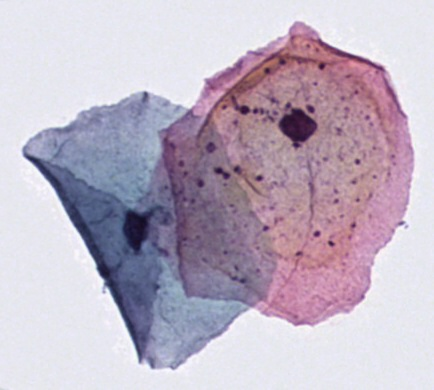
Urine cytology, liquid-based preparation, Papanicolaou stain.
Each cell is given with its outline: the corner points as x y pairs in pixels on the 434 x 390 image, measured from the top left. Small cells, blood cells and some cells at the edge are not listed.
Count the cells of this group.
In this view: 2 superficial squamous cells.
Superficial squamous epithelial cell at [295 22 283 39 254 52 244 53 231 68 204 79 201 95 190 112 181 121 159 132 159 162 144 188 137 211 155 250 173 279 184 284 189 299 209 299 254 309 282 323 306 328 327 323 355 310 363 303 371 286 373 262 377 252 392 240 407 209 410 185 415 172 415 149 410 137 410 120 400 107 389 70 368 58 324 43 307 24]
Superficial squamous epithelial cell at [138 91 113 105 101 105 83 111 72 124 61 129 45 129 25 143 23 156 52 184 65 211 85 239 94 263 125 319 125 325 137 348 139 361 155 369 174 369 222 334 243 309 259 305 270 288 277 268 277 255 267 231 252 209 241 177 231 163 223 135 208 112 197 107 189 110 179 108 163 97]